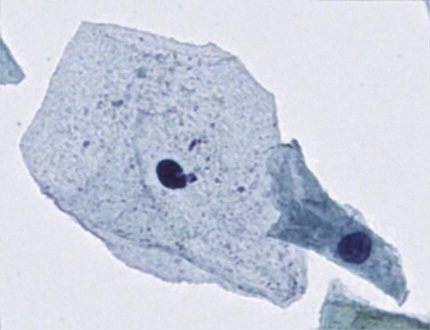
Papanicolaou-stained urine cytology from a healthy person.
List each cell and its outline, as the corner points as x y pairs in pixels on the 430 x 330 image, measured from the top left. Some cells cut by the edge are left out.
1. Superficial squamous cell: [84 21 67 46 60 67 18 144 20 160 40 193 80 227 96 235 104 244 108 255 120 264 172 284 210 282 232 295 261 299 279 309 293 305 307 286 306 227 301 206 294 193 294 176 289 169 275 122 273 98 232 50 225 50 213 43 189 47 178 40 156 37 143 30 123 29 115 23]
2. Superficial squamous cell: [273 148 267 157 267 166 273 177 273 193 279 209 273 235 299 249 309 249 323 255 357 278 377 287 395 304 405 305 409 290 403 274 401 256 396 248 367 225 365 217 357 208 341 205 329 199 308 170 303 153 295 142 289 141]
Cells identified: 2 superficial squamous cells.